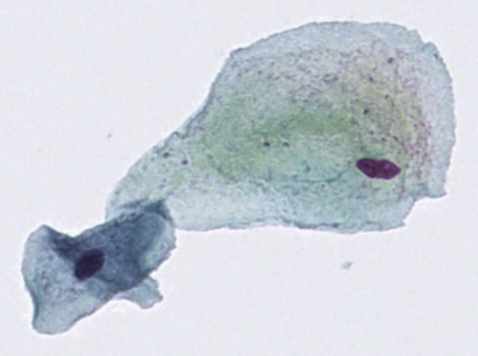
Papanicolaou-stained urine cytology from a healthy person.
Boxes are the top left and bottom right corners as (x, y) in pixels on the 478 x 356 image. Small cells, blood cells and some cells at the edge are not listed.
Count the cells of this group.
2 superficial squamous cells.
Superficial squamous cells: (107, 22), (455, 234); (21, 204), (175, 334)